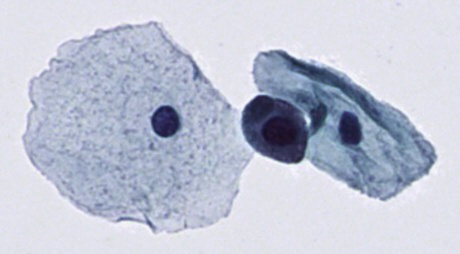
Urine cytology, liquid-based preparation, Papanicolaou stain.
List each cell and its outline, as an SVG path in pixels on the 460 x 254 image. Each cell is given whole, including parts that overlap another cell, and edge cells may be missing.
1. Superficial squamous cell: d="M256 55L253 67L256 89L279 113L297 148L321 172L356 192L381 200L403 191L428 173L435 161L433 147L395 105L379 100L343 72L318 61L292 58L281 49Z"
2. Urothelial cell: d="M261 93L247 102L242 109L244 137L250 147L264 157L295 165L306 157V119L292 103Z"
3. Superficial squamous cell: d="M63 43L46 69L28 85L32 107L24 133V149L35 167L53 182L70 203L87 214L108 221H143L156 233H178L184 229L208 227L223 219L234 203L240 187V173L250 163L252 150L245 135L243 118L200 71L191 54L176 45L166 29L156 21L99 29L90 37Z"
In this view: 2 superficial squamous cells and 1 urothelial cell.